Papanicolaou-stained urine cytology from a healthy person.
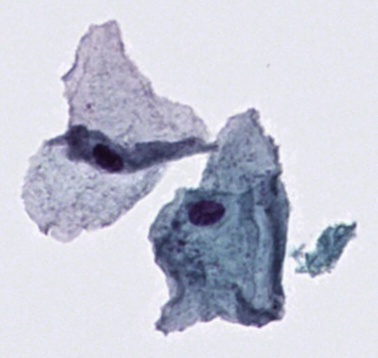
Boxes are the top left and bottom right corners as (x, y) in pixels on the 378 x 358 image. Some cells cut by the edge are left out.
Superficial squamous cell at (63, 21), (211, 175)
Superficial squamous cell at (23, 127), (163, 243)
Superficial squamous cell at (149, 109), (291, 333)
Cells identified: 3 superficial squamous cells.